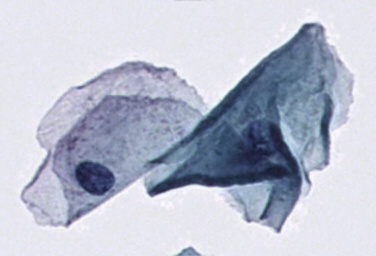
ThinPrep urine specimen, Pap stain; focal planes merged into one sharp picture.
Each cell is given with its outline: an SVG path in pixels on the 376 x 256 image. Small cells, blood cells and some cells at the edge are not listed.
- d="M220 115L196 88L171 68L149 64L140 59L122 62L87 83L71 88L48 109L35 133L44 149L43 158L23 186L20 202L42 229L57 230L71 227L81 217L109 202L148 170L210 132L220 123Z": superficial squamous cell
- d="M323 26L317 22L304 25L291 41L268 54L253 71L245 75L217 107L202 118L187 138L170 148L150 166L144 176L147 192L156 196L183 186L223 188L226 191L227 202L241 213L243 219L258 222L272 231L280 232L289 212L308 186L306 173L321 170L330 161V134L335 126L346 122L352 103L354 78L328 43Z": superficial squamous cell
Cells identified: 2 superficial squamous cells.